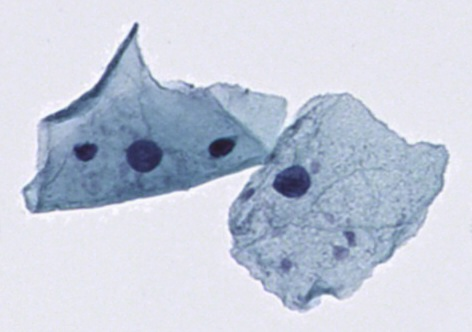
Papanicolaou-stained urine cytology from a healthy person.
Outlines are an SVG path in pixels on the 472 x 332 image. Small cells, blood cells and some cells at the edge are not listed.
Superficial squamous cell at d="M286 100L280 96L260 94L232 84H215L206 88H198L180 80L160 84L148 72L140 51L138 30L133 28L116 50L97 85L68 108L46 116L39 124L38 170L34 180L23 190L22 198L26 208L35 214L54 210L98 208L136 198L178 192L204 184L213 178L250 170L264 164L272 153L288 114Z"
Superficial squamous cell at d="M350 94H322L306 102L294 120L284 128L266 162L248 178L228 212V230L232 234L231 256L263 287L278 296L286 307L296 312L312 310L325 294L340 300L352 296L378 264L386 261L420 230L431 202L444 188L448 151L442 144H409Z"
2 superficial squamous cells.